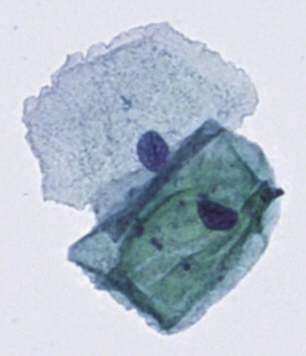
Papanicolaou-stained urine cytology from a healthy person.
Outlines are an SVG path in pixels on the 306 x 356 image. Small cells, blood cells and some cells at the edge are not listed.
Superficial squamous cell at d="M257 90L242 69L229 64L201 42L181 36L165 22L127 30L117 34L107 44H93L85 54H72L56 72L50 86L38 96L27 98L23 104L25 137L39 160L43 175V198L47 202H58L71 208H89L100 220L118 216L139 218L147 215L183 184L190 167L221 136L235 131L255 111L259 104Z"
Superficial squamous cell at d="M215 122H208L200 127L177 150L170 165L163 172L141 184L131 186L120 205L114 210L100 214L94 228L73 242L67 250L68 260L84 271L95 288L111 294L123 307L135 310L160 334H178L192 327L215 302L233 290L265 252L281 213L283 192L276 184L273 168L262 150L249 138Z"
Cells identified: 2 superficial squamous cells.